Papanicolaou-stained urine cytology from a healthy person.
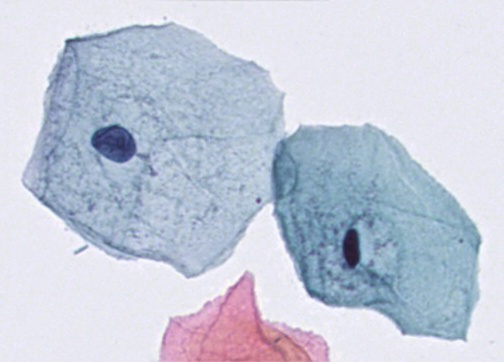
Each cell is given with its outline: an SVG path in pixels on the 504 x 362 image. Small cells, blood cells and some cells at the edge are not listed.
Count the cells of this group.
2 superficial squamous cells.
1. Superficial squamous cell: d="M67 41L49 77L48 89L44 95V121L30 162L22 174L23 186L68 227L116 259L161 261L172 265L179 274L189 279L224 263L255 215L268 202L293 188L298 174L286 135L284 95L272 83L268 71L254 61L232 57L200 34L172 23L156 26L134 25Z"
2. Superficial squamous cell: d="M288 135L278 145L270 168L272 211L282 241L304 289L315 300L331 307L378 311L388 317L404 335L437 337L452 341L464 339L468 333L472 311L480 297L478 251L482 239L476 225L455 198L410 157L400 141L380 131L378 127L306 125Z"